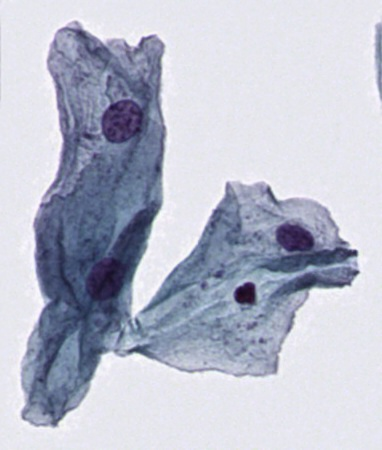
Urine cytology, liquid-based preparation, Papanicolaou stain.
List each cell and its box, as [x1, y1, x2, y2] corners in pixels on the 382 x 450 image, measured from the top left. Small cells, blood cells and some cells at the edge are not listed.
Superficial squamous cells: [35, 21, 167, 271]; [113, 181, 359, 377]; [70, 197, 161, 384]
3 superficial squamous cells.